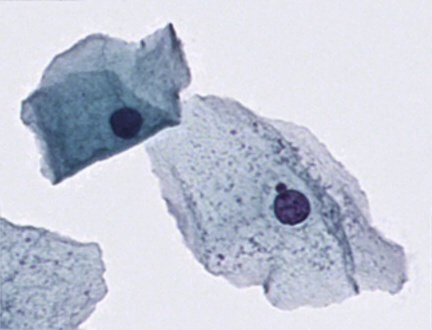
Papanicolaou-stained urine cytology from a healthy person.
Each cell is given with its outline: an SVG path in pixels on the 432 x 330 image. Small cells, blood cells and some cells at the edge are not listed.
- d="M173 26L166 25L138 43L100 33L89 35L53 59L38 89L20 105L22 123L33 133L42 153L40 171L52 183H60L90 163L122 153L158 131L178 124L182 115L180 95L190 83V70L182 43Z": superficial squamous epithelial cell
- d="M149 141L146 149L168 211L175 219L185 243L208 272L226 278L237 287L262 285L271 304L284 311H292L298 307H327L341 303L362 291L375 289L396 295L407 280L408 261L400 245L386 239L373 227L368 201L356 179L311 132L302 126L288 121L264 119L236 100L215 95H194L182 103L177 122Z": superficial squamous epithelial cell
2 superficial squamous cells.